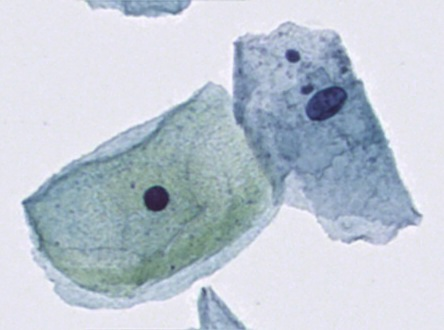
Touching or overlapping cells in a urine cytology slide.
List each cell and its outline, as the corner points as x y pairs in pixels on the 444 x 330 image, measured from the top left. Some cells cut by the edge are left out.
- [239 37 234 43 232 113 280 201 315 214 329 237 342 243 366 241 384 245 402 227 418 224 422 216 399 177 382 125 370 106 362 81 354 73 350 57 338 33 330 29 308 29 287 21 267 35 248 33]: superficial squamous epithelial cell
- [293 131 272 114 242 105 230 98 222 85 203 85 186 102 172 107 152 121 133 126 73 161 24 199 22 208 32 237 34 260 48 273 60 297 76 307 123 311 140 303 172 298 200 279 212 275 246 249 277 215 284 202 286 182 298 156 298 139]: superficial squamous epithelial cell
2 superficial squamous cells.